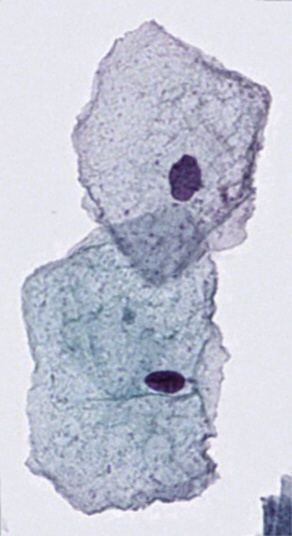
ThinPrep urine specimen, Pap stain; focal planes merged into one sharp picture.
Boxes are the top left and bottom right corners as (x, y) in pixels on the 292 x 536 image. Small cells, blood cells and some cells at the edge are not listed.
Superficial squamous cells: (72, 20), (272, 286); (20, 204), (230, 514)
In this view: 2 superficial squamous cells.